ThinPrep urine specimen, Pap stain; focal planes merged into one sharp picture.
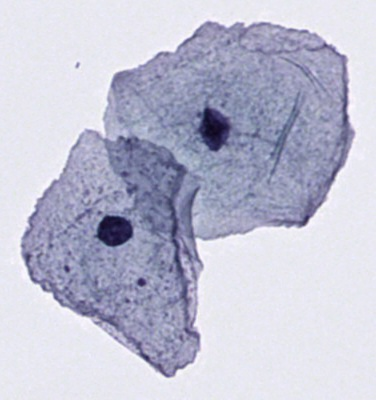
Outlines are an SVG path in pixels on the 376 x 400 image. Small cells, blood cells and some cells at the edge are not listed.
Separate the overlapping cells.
Cells identified: 2 superficial squamous cells.
- d="M112 78L104 114V142L111 168L122 178L142 213L150 221L200 240H219L265 226L299 228L304 225L329 192L335 176L346 161L354 139V128L346 112L347 60L321 37L306 30H293L268 22L252 26L239 22L227 28L217 22H206L197 29L193 37L182 42L176 52H161L138 68L123 70Z": superficial squamous cell
- d="M84 130L73 146L62 174L40 196L28 220L22 238V256L28 275L37 286L50 292L64 308L89 317L116 342L149 363L162 376L172 378L177 371L191 363L200 350V334L194 320L198 311L196 286L204 264L196 248L190 220L196 182L173 155L153 142L137 138H105L94 130Z": superficial squamous cell